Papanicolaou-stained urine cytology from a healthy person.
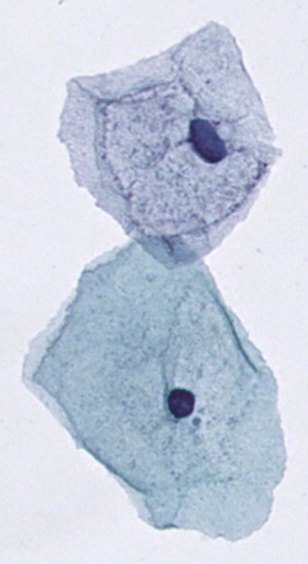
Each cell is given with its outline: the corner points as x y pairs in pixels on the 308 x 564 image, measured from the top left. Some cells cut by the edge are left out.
1. Superficial squamous cell: [215 22 206 24 158 56 145 58 114 72 70 78 66 84 66 100 58 126 58 138 68 150 76 184 86 188 96 204 114 216 124 231 154 260 170 268 179 268 201 259 219 245 238 222 243 221 258 198 271 166 281 155 280 148 272 142 274 132 270 128 262 100 244 68 236 40 229 31]
2. Superficial squamous cell: [144 232 100 255 87 265 78 280 74 296 30 342 22 368 22 380 29 391 72 434 79 447 90 452 117 477 142 520 158 530 187 528 211 538 235 542 248 537 268 520 272 510 273 489 282 480 286 469 286 447 278 416 276 379 249 340 240 320 219 294 212 273 202 262 204 253 197 243 177 232]
2 superficial squamous cells.